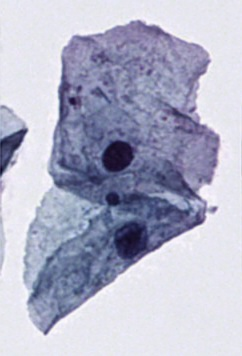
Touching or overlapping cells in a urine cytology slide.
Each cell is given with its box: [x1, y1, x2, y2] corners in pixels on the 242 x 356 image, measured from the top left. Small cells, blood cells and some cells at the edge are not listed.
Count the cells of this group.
In this view: 2 superficial squamous cells.
Superficial squamous cell at [47, 20, 221, 208]
Superficial squamous cell at [23, 178, 207, 334]